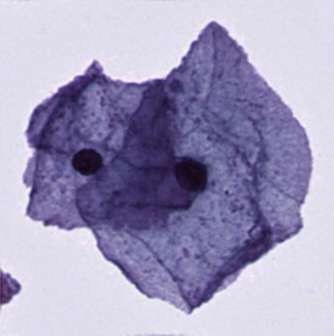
Touching or overlapping cells in a urine cytology slide.
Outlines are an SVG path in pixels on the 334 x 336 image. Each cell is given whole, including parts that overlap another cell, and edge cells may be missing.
1. Superficial squamous cell: d="M95 60L83 73L40 103L29 119L25 140L33 153L23 172V183L29 190L27 215L45 226L64 230L84 226L95 231L122 230L149 234L161 227L168 215L195 190L177 154V124L173 100L167 86L160 80H148L143 84L109 78L102 64Z"
2. Superficial squamous cell: d="M218 22H211L201 30L182 62L164 81L149 80L143 84L141 102L127 123L118 154L77 194V210L81 220L95 233L97 245L107 260L117 264L140 293L148 298L169 302L183 312H191L206 303L217 292L228 287L245 266L303 228L301 204L307 196L313 168L311 148L303 126L295 120L289 106L259 76L239 44Z"
2 superficial squamous cells.